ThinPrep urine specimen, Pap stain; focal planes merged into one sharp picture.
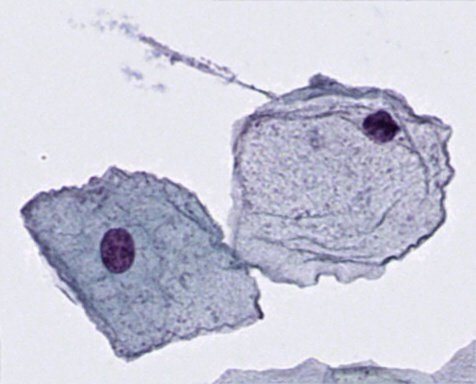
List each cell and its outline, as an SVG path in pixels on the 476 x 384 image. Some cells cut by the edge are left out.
Superficial squamous epithelial cell at d="M448 125L433 116L414 114L404 98L394 92L353 88L320 74L313 75L303 88H296L279 96L233 124L234 167L230 182L232 208L226 224L228 244L244 263L268 279L282 284L310 288L324 276L338 282L380 278L390 263L402 260L425 245L446 220L444 189L454 177L448 158V141L452 136Z"
Superficial squamous epithelial cell at d="M20 211L24 228L38 244V250L56 275L59 288L85 309L92 323L109 340L114 354L125 362H132L172 342L191 340L204 334H230L252 326L264 318L260 304V286L248 264L225 242L221 226L202 200L191 189L169 178L143 170L128 172L114 166L99 177L88 180L84 186H64L58 190L39 192L29 199Z"
In this view: 2 superficial squamous cells.